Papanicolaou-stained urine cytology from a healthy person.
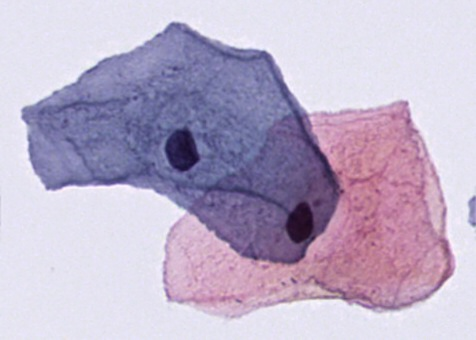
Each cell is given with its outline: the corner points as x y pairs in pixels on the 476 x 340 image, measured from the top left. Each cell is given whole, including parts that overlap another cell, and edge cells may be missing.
Superficial squamous epithelial cell at [23 109 22 120 28 127 30 162 43 185 49 189 130 184 154 190 198 216 221 241 250 258 275 262 296 259 314 238 326 230 338 202 338 179 312 132 307 113 288 90 274 58 263 50 226 46 198 34 181 22 171 24 130 52 102 60 70 86]
Superficial squamous epithelial cell at [407 102 398 100 377 108 318 110 312 114 298 112 278 122 247 167 208 191 190 214 177 219 170 228 162 260 162 286 166 298 174 304 185 304 217 318 242 318 254 310 304 300 341 300 372 312 406 310 436 294 455 272 456 261 446 235 448 210 440 178 426 142 412 122]
In this view: 2 superficial squamous cells.